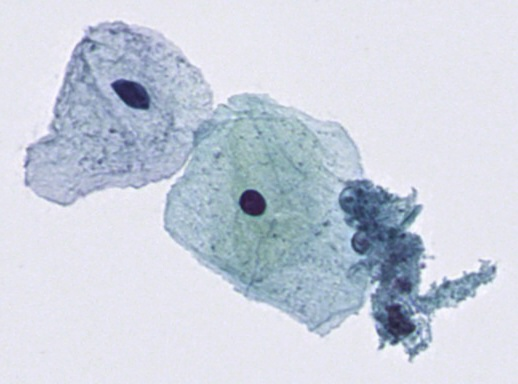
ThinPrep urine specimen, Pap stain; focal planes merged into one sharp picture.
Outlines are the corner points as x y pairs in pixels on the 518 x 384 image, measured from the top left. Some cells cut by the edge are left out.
Superficial squamous epithelial cell at [159 33 125 22 105 22 89 29 84 39 75 46 57 94 49 132 25 151 23 180 40 197 69 206 86 195 106 188 142 188 151 182 165 180 183 168 199 144 215 132 221 117 219 109 215 108 215 98 207 80 177 46]
Superficial squamous epithelial cell at [232 96 227 103 216 104 209 118 201 121 194 130 191 162 173 182 164 201 163 228 194 260 230 285 235 293 249 302 262 302 275 307 302 324 313 335 324 336 360 311 369 297 372 272 378 264 372 254 374 224 365 216 365 192 373 189 372 183 360 168 353 138 341 125 278 105 266 96]
2 superficial squamous cells.